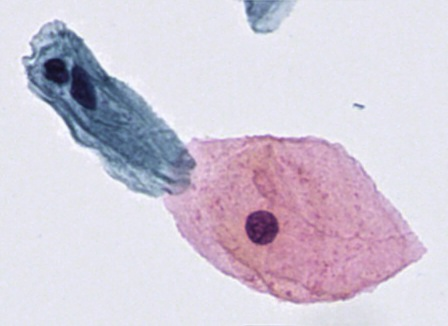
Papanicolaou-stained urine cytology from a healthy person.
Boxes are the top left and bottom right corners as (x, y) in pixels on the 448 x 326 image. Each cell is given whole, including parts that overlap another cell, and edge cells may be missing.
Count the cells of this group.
2 superficial squamous cells.
1. Superficial squamous epithelial cell: (22, 19), (194, 197)
2. Superficial squamous epithelial cell: (163, 135), (426, 303)